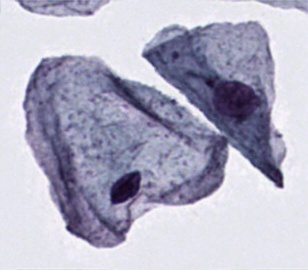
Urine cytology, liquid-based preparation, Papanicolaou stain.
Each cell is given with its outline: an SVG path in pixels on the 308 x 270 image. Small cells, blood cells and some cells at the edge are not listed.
1. Superficial squamous cell: d="M156 33L143 50L145 60L162 79L178 88L200 107L201 112L226 135L234 147L245 154L253 166L275 184L284 185L280 167L286 155V144L282 133L272 124V103L276 97V66L268 34L257 21L212 23L195 29L168 25Z"
2. Superficial squamous cell: d="M34 69L24 97V136L35 160L47 175L50 195L66 229L78 238L100 249H112L125 240L137 219L158 205H190L218 190L224 181V169L230 153L228 142L180 101L154 87L118 77L98 57H47Z"
Cells identified: 2 superficial squamous cells.